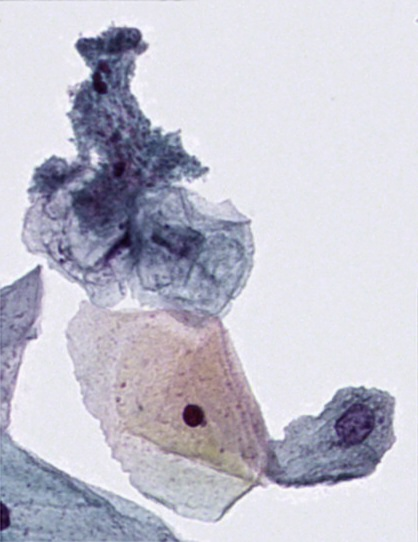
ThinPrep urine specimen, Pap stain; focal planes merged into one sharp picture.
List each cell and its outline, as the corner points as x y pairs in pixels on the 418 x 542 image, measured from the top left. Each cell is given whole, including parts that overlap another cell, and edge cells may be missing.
1. Superficial squamous epithelial cell: [79 155 59 181 48 184 33 183 30 186 31 203 23 219 21 239 29 252 46 257 51 269 55 269 65 279 81 285 90 302 100 307 115 307 129 291 131 277 143 248 143 240 135 223 143 200 143 188 137 175 127 164 121 161 107 161 97 165 89 155]
2. Superficial squamous epithelial cell: [152 189 139 200 127 227 128 291 142 307 160 307 189 327 201 327 228 310 249 279 255 256 251 223 230 201 210 203 193 191 174 185]
3. Superficial squamous epithelial cell: [85 301 68 322 65 330 73 373 86 409 101 424 108 445 129 476 131 485 143 497 179 517 204 523 219 521 239 497 268 478 275 458 274 445 263 413 250 389 226 327 215 316 195 307 180 305 153 311 109 311]
4. Superficial squamous epithelial cell: [394 399 385 391 369 387 340 389 322 412 293 419 285 427 280 440 269 447 263 464 263 476 267 481 281 487 337 485 369 477 383 455 395 444]
In this view: 4 superficial squamous cells.